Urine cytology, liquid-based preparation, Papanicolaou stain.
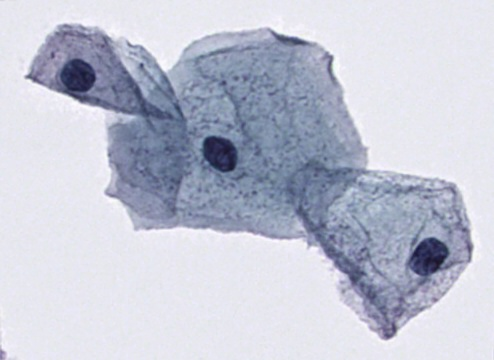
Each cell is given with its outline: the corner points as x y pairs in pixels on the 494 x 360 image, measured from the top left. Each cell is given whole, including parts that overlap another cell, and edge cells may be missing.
1. Superficial squamous cell: [25 77 55 93 69 96 82 107 112 111 118 115 185 121 173 87 150 51 133 45 126 37 113 39 104 30 91 25 71 24 53 28 31 59]
2. Superficial squamous cell: [329 51 320 44 281 35 273 28 259 27 198 37 183 49 165 71 148 65 132 68 117 82 106 106 111 172 107 193 122 203 139 229 218 225 285 240 302 240 323 230 331 222 337 200 363 177 370 155 369 147 362 141 357 125 351 120 343 97 343 87 334 76 334 60]
3. Superficial squamous cell: [313 164 298 174 293 182 296 213 305 226 309 241 324 251 341 270 343 280 339 287 339 296 376 335 384 340 391 340 413 316 432 307 449 291 473 257 471 225 462 194 455 184 437 178 367 170 358 166]
3 superficial squamous cells.